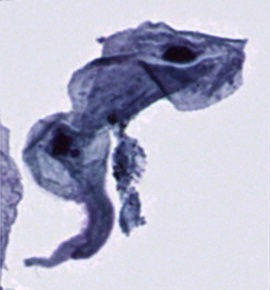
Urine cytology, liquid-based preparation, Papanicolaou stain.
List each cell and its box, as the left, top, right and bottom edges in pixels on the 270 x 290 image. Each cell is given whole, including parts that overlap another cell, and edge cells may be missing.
1. Superficial squamous cell: left=68, top=21, right=248, bottom=130
2. Superficial squamous cell: left=21, top=111, right=115, bottom=267
Cells identified: 2 superficial squamous cells.